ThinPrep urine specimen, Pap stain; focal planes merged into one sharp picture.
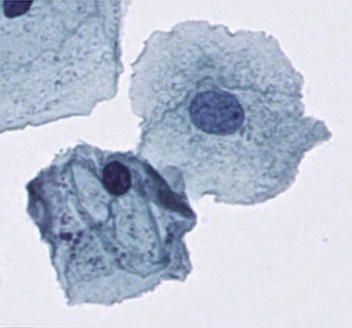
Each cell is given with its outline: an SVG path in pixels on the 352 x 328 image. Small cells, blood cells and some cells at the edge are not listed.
1. Superficial squamous epithelial cell: d="M149 37L132 66L128 98L133 112L142 122L136 148V158L140 161L138 183L154 202L173 204L184 199L196 200L212 196L226 204L253 206L289 189L296 180L298 165L304 152L330 138V132L324 123L306 116L302 101L303 77L270 35L255 30L232 32L221 24L188 20L180 22L171 31L156 32Z"
2. Superficial squamous epithelial cell: d="M28 182L27 213L38 224L40 234L48 245L52 266L70 305L111 306L150 292L164 280L183 282L192 272V260L184 238L196 226L198 218L190 209L182 175L178 171L162 172L138 156L124 152H106L91 144H78L62 152Z"
Cells identified: 2 superficial squamous cells.